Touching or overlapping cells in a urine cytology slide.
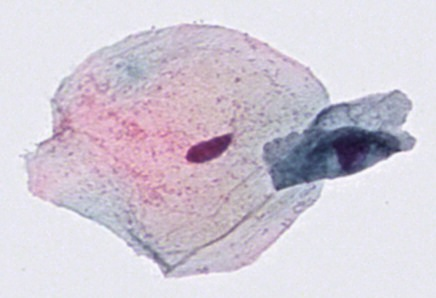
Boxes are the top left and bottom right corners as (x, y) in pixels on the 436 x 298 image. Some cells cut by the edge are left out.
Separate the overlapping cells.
2 superficial squamous cells.
Superficial squamous epithelial cell at (264, 91), (416, 189)
Superficial squamous epithelial cell at (26, 23), (330, 279)